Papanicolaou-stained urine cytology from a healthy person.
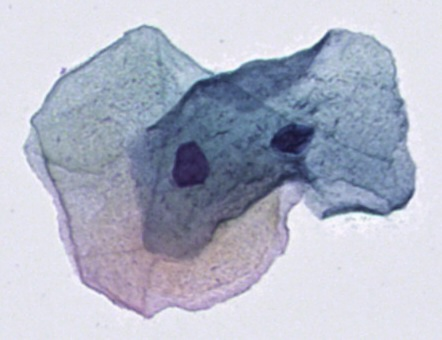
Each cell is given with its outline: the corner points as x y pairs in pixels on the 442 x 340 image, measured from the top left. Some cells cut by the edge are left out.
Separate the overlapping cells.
2 superficial squamous cells.
1. Superficial squamous cell: [390 51 373 36 335 28 328 31 309 50 273 60 252 60 235 72 195 82 165 116 143 130 129 146 129 173 137 205 141 210 143 238 148 247 173 258 186 258 206 245 221 224 235 219 263 195 289 182 295 182 303 188 303 200 318 218 352 212 382 216 405 207 415 192 417 168 407 149 407 108 399 92 395 61]
2. Superficial squamous cell: [145 24 133 28 115 44 101 50 91 60 58 79 40 111 31 120 31 132 23 150 30 166 55 201 59 238 81 282 109 298 117 307 144 318 151 318 169 306 185 310 207 310 251 290 289 243 287 214 305 197 307 172 298 156 280 146 276 123 259 101 235 96 224 80 211 78 194 59 174 47 162 31]